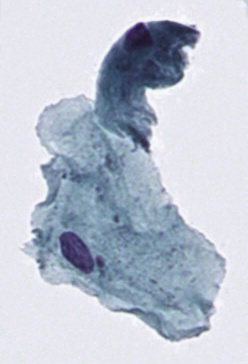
Papanicolaou-stained urine cytology from a healthy person.
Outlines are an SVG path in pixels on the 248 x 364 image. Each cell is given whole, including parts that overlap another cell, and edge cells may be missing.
1. Superficial squamous epithelial cell: d="M180 20L155 19L139 22L124 30L102 59L94 82L92 105L105 132L125 146L156 152L150 150L156 135L155 123L147 106L150 90L166 88L182 79L187 70L186 55L202 37L200 29Z"
2. Superficial squamous epithelial cell: d="M46 106L38 117L36 136L52 154L40 167V174L48 184V196L39 203L30 217L32 236L24 246L25 253L37 261L41 277L52 284L74 285L90 296H96L109 310L137 316L170 342H183L207 333L216 312V294L228 266L224 256L211 241L185 223L172 198L164 190L158 166L150 150L152 126L124 110L99 108L85 96L70 97Z"
In this view: 2 superficial squamous cells.